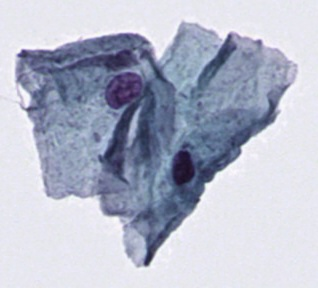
Papanicolaou-stained urine cytology from a healthy person.
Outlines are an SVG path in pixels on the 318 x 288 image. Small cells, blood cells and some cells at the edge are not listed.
1. Superficial squamous epithelial cell: d="M142 35L120 32L78 40L54 50H22L17 54L15 78L27 95L25 114L33 124V138L41 162L43 187L49 197L89 198L104 194H133L140 203H148L154 178L175 129L177 112L175 88L159 71L153 46Z"
2. Superficial squamous epithelial cell: d="M281 49L266 47L260 40H250L235 33L223 39L209 29H202L187 21L180 22L170 47L155 62L130 100L101 163V210L108 219L115 221L125 231L123 252L136 268L150 266L155 255L192 216L204 194L205 186L236 163L243 145L263 132L283 113L279 110L280 101L297 81L299 67Z"
Cells identified: 2 superficial squamous cells.